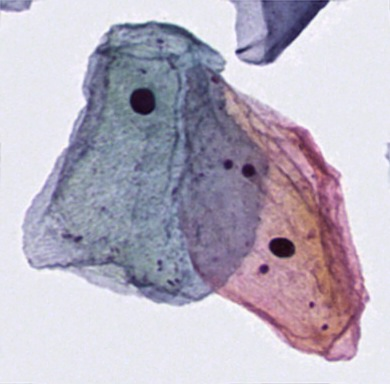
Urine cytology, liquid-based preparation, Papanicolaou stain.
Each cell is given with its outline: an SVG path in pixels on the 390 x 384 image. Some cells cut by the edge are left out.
Superficial squamous cell at d="M118 24L105 34L87 62V73L83 82L85 106L77 115L67 148L58 156L45 185L28 208L23 220V252L27 262L38 270H65L123 296H139L160 304L186 306L222 289L255 246L271 200V164L267 149L259 136L247 128L229 107V88L221 77L225 60L219 52L177 25L164 22Z"
Superficial squamous cell at d="M193 72L187 78L177 107L179 147L173 185L175 220L191 268L209 290L254 314L289 347L331 362L353 360L359 348L361 315L369 302V294L347 216L341 174L326 162L313 136L303 127L265 103L237 92L219 75L209 70Z"
In this view: 2 superficial squamous cells.